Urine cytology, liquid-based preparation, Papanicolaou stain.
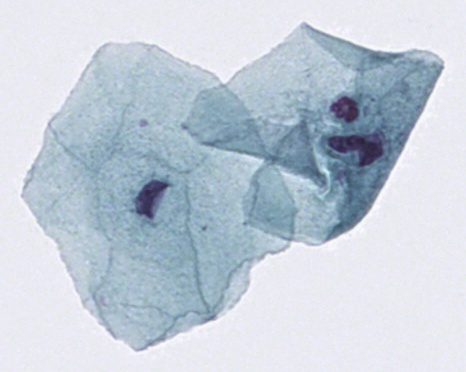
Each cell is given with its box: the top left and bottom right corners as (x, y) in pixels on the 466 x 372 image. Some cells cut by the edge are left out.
- (185, 24), (443, 246): superficial squamous epithelial cell
- (21, 42), (317, 350): superficial squamous epithelial cell
Cells identified: 2 superficial squamous cells.